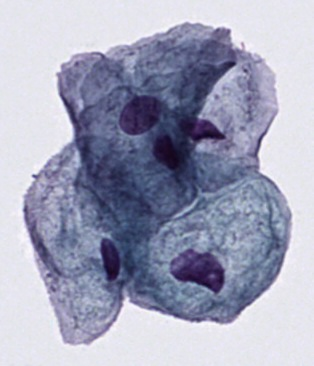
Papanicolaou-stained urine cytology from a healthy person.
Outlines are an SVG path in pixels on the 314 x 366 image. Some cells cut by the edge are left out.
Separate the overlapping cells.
4 superficial squamous cells.
1. Superficial squamous cell: d="M149 44L138 53L133 76V95L144 136L164 171L180 184L200 193H216L246 176H253L260 169V149L265 133L278 115L279 94L274 71L259 54L256 56L246 50H237L231 45L215 41L169 40Z"
2. Superficial squamous cell: d="M225 27L214 29L198 23H181L170 31L145 37L135 44L119 45L105 55L80 53L66 62L59 71L57 90L69 112L75 132V146L81 157L79 196L89 215L107 232L117 237L147 239L162 222L195 201L201 188L195 122L205 101L229 71L235 52L231 35Z"
3. Superficial squamous cell: d="M121 137L75 136L67 139L45 161L23 194V217L32 255L52 304L59 332L64 341L80 346L94 343L110 331L150 268L148 243L153 231L151 204L140 173L141 161L138 151L131 141Z"
4. Superficial squamous cell: d="M188 150L163 180L149 187L139 197L128 215L124 227L126 286L135 305L150 306L189 323H232L249 304L264 294L279 274L293 226V209L285 191L265 178L219 160L197 157Z"